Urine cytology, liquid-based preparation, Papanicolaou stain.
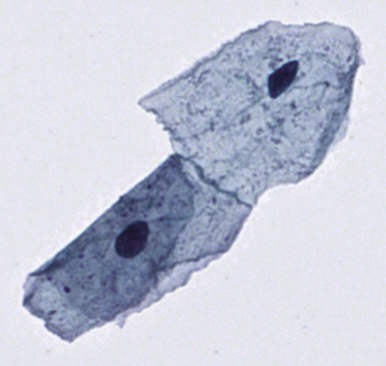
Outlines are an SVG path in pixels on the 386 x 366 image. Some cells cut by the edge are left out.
- d="M351 29L332 23L283 25L278 21H267L255 29H249L213 54L197 61L192 68L149 92L142 97L139 105L156 118L168 134L173 151L187 157L204 181L247 204L255 205L262 193L269 188L299 183L310 176L321 165L327 151L347 132L353 77L363 60L361 43Z": superficial squamous cell
- d="M252 203L231 189L212 181L191 159L173 155L124 194L76 240L30 274L23 290V307L41 319L52 334L67 341H75L85 331L99 325L123 323L135 311L145 309L169 292L183 287L193 273L205 269L211 261L225 253L251 215Z": superficial squamous cell
In this view: 2 superficial squamous cells.